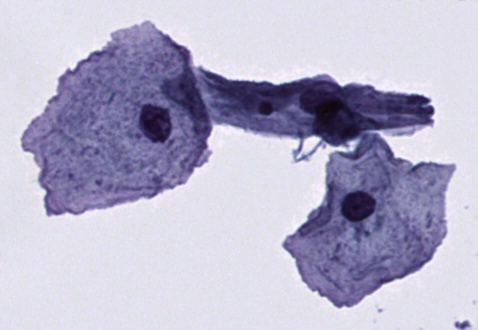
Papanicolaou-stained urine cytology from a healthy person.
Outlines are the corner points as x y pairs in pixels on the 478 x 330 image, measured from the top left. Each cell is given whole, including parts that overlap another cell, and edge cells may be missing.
Superficial squamous cell at [165 83 165 91 171 99 189 112 219 125 230 125 267 137 302 139 318 135 332 145 345 145 356 138 363 129 354 118 342 89 331 75 315 75 289 83 234 81 207 70 188 68]
Superficial squamous cell at [151 22 143 21 138 25 113 31 105 47 64 73 57 84 57 95 22 135 22 147 33 156 41 169 39 183 45 191 45 209 49 214 80 215 93 209 149 199 163 189 187 181 195 169 211 157 209 137 213 121 199 91 191 53 188 48 161 33]
Superficial squamous cell at [452 164 409 163 393 156 385 141 375 133 359 138 350 149 333 152 325 169 325 201 311 211 303 225 283 243 284 250 294 259 299 275 307 287 329 299 335 306 353 307 381 285 419 271 432 258 447 235 445 192 455 173]
In this view: 3 superficial squamous cells.